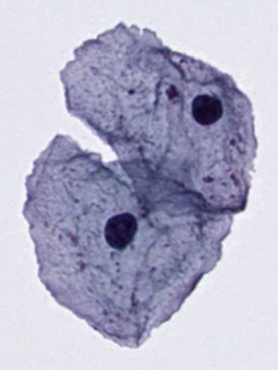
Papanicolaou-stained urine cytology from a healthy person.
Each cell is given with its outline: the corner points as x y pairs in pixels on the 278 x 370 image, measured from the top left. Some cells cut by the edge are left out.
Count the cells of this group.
Cells identified: 2 superficial squamous cells.
- [78 47 73 61 61 73 65 89 65 106 73 117 89 127 119 157 143 197 152 203 198 215 234 215 244 209 251 187 257 141 253 128 253 107 229 75 189 55 172 51 151 29 139 29 126 23 117 24]: superficial squamous cell
- [59 135 37 157 25 181 27 199 23 205 23 216 29 223 29 235 37 250 37 275 56 302 115 344 136 349 147 341 153 327 164 324 173 317 202 276 220 261 221 243 231 229 231 217 226 211 207 202 189 185 165 173 153 162 142 157 104 161 100 154 82 150 69 136]: superficial squamous cell